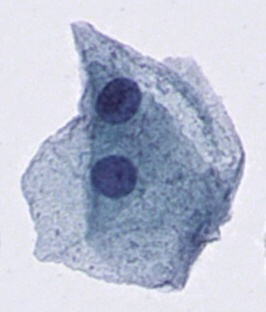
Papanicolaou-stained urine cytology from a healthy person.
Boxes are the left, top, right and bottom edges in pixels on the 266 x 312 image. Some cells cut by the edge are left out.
Superficial squamous cell at left=73, top=23, right=244, bottom=289
Superficial squamous cell at left=21, top=98, right=231, bottom=292
2 superficial squamous cells.